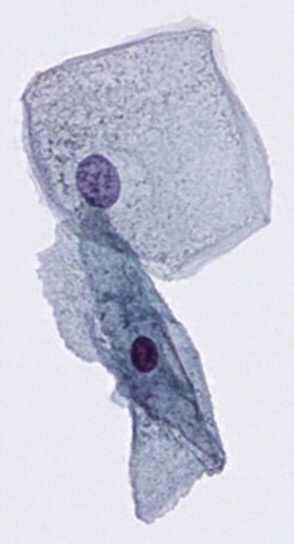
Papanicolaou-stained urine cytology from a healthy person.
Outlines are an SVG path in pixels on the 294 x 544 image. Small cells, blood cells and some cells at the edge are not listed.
Superficial squamous epithelial cell at d="M199 20L185 19L119 46L70 58L58 66L37 73L26 86L21 98V140L29 161V172L37 184L41 200L60 222L59 228L77 234L86 260L93 266L107 262L135 266L159 280H182L199 272L215 257L234 249L247 236L265 228L271 220V174L267 152L255 124L219 66L217 36L214 29Z"
Superficial squamous epithelial cell at d="M91 210L77 220L62 222L57 226L55 244L38 256L37 273L45 300L52 306L57 329L67 348L81 360L99 362L111 370L117 382L113 390V401L121 406H128L133 414L129 482L136 516L141 521L150 523L174 509L199 478L214 476L226 466L227 457L214 420L211 395L205 382L203 363L198 350L125 240L112 228L103 212Z"
2 superficial squamous cells.